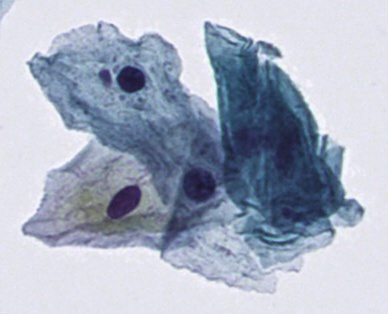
Papanicolaou-stained urine cytology from a healthy person.
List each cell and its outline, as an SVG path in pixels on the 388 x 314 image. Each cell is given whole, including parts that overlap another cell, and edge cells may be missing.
- d="M28 64L30 73L50 103L57 108L68 128L89 131L106 147L134 155L159 179H167L182 170L200 132L206 126L216 124L212 107L189 92L181 82L182 65L177 50L156 33L142 35L138 41H132L113 24L102 21L95 25L78 27L58 36L52 41L46 55H35Z": superficial squamous epithelial cell
- d="M206 23L204 38L216 77L218 113L228 151L226 187L229 196L240 208L254 209L275 221H283L292 216L314 218L332 215L346 197L340 179L344 157L341 146L338 143L328 144L320 137L316 121L304 97L274 63L278 57L276 48L268 43L251 41L228 27Z": superficial squamous epithelial cell
- d="M198 124L182 121L171 125L114 127L99 132L73 160L47 174L44 179L42 202L35 215L22 227L24 234L52 247H150L160 251L189 234L206 217L204 194L217 180L213 170L192 157L190 142L199 129Z": superficial squamous epithelial cell
- d="M210 109L201 116L192 142L186 171L175 201L163 258L219 282L272 294L277 280L283 274L296 268L343 230L358 222L363 216L364 207L356 197L335 182L265 147L239 130L225 116Z": superficial squamous epithelial cell
In this view: 4 superficial squamous cells.